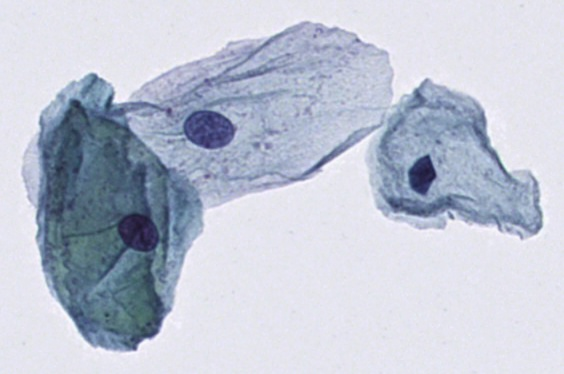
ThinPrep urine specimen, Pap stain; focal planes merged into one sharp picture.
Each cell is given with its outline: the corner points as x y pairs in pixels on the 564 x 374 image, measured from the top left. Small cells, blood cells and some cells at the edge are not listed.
Superficial squamous cell at [390 57 380 47 360 41 351 32 317 23 298 23 265 39 232 41 212 57 188 63 158 76 137 90 128 103 111 103 102 111 101 120 114 148 113 158 100 163 82 160 59 187 49 210 72 228 82 230 121 221 137 211 146 212 154 219 169 216 181 225 206 207 220 205 247 193 276 189 288 183 310 179 328 162 367 138 385 123 392 103 394 73]
Superficial squamous cell at [393 106 383 126 370 141 366 152 368 177 374 201 385 216 416 229 442 229 457 219 474 225 494 227 504 234 528 239 540 231 542 211 538 181 526 169 510 171 503 166 489 141 486 116 479 102 464 93 447 89 427 79 417 90]
Superficial squamous cell at [104 109 92 118 77 150 62 160 48 177 36 205 36 243 42 255 46 283 66 313 74 319 82 337 101 349 134 351 144 340 159 333 165 317 174 305 174 294 187 251 204 227 204 205 188 177 179 171 166 168 112 110]
In this view: 3 superficial squamous cells.